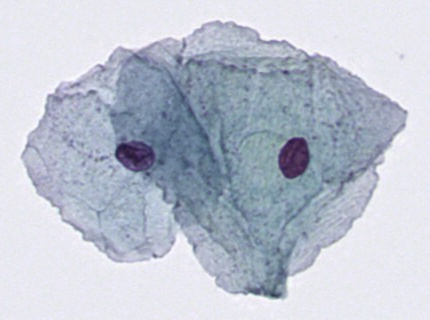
ThinPrep urine specimen, Pap stain; focal planes merged into one sharp picture.
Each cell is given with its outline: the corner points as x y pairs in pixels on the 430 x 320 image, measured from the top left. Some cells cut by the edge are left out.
- [119 48 111 54 107 64 92 68 78 80 63 82 54 89 45 102 45 114 26 142 21 160 38 192 57 208 65 223 70 224 109 259 116 262 142 262 168 255 175 246 178 230 205 216 221 187 223 172 220 162 210 148 204 128 191 110 179 80 167 62 159 56 141 50 135 52]: superficial squamous cell
- [132 52 119 67 109 106 109 115 117 134 118 156 132 168 149 171 173 202 175 222 193 247 197 260 218 287 232 294 257 294 283 300 287 294 287 278 307 269 325 246 343 238 367 208 379 181 375 168 406 124 406 112 399 104 373 91 363 80 327 56 307 54 282 40 259 38 251 29 231 22 209 22 192 33 187 40 168 38]: superficial squamous cell
2 superficial squamous cells.